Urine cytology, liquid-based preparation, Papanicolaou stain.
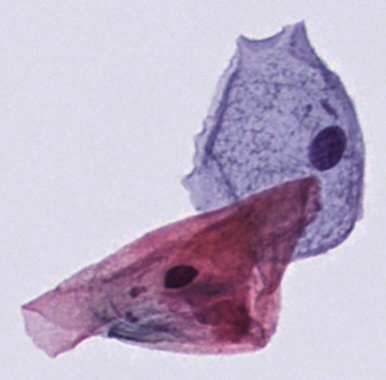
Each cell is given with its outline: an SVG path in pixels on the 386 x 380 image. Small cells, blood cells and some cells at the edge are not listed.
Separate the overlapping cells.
Cells identified: 2 superficial squamous cells.
- d="M301 22L284 27L275 36L259 40L247 36L238 38L235 43V55L229 68L221 76L209 114L195 139L191 172L183 178L184 189L189 192L196 209L204 215L211 230L215 260L229 272H237L264 260L285 266L295 258L323 254L344 241L363 214L365 143L357 113L339 78L309 44L307 30Z": superficial squamous epithelial cell
- d="M317 190L311 180L303 178L251 196L229 208L201 212L147 232L104 261L76 273L38 298L23 304L21 312L25 329L36 346L52 358L71 351L81 341L95 336H107L131 346L177 354L234 356L258 352L270 343L279 324L283 308V275L287 264L295 256L297 239L303 231L310 208L317 200Z": superficial squamous epithelial cell